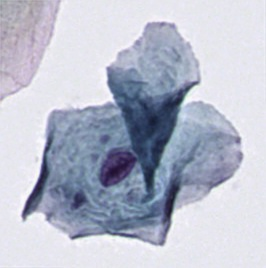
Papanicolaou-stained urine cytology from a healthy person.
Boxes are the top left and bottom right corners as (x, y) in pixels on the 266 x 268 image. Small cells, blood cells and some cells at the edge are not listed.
Superficial squamous cells: (107, 22), (201, 168); (23, 94), (243, 246)
2 superficial squamous cells.